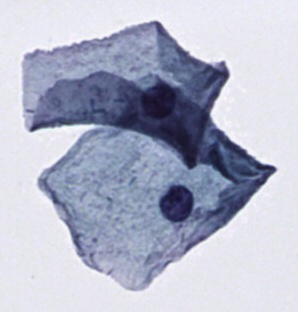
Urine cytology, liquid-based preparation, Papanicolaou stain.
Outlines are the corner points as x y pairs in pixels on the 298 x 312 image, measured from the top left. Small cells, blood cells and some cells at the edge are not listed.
1. Superficial squamous epithelial cell: [229 68 223 62 207 64 193 58 178 45 161 23 153 20 143 22 113 36 77 42 55 50 34 50 25 55 23 120 27 130 80 124 134 130 151 136 174 151 185 166 195 168 203 161 205 139 211 129 209 113 228 80]
2. Superficial squamous epithelial cell: [161 72 148 74 128 84 124 92 126 102 109 111 54 168 46 170 37 180 41 192 70 233 80 263 115 278 124 290 130 292 146 287 154 275 175 257 233 221 277 172 277 168 263 166 247 156 241 144 230 139 209 113 181 92 174 80]
Cells identified: 2 superficial squamous cells.